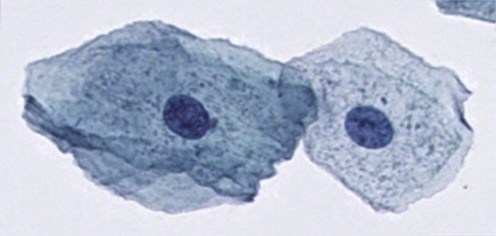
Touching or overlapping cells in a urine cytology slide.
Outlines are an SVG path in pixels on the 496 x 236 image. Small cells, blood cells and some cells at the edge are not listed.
Superficial squamous cell at d="M356 28L338 40L293 58L286 64L278 80V96L286 118L300 128L303 148L314 164L342 182L375 211L398 214L416 201L444 190L456 178L474 140V130L464 116V104L470 96V90L448 68L430 65L386 34L368 28Z"
Superficial squamous cell at d="M26 66L22 88L24 122L34 132L52 140L58 149L73 155L86 176L98 185L126 200H133L152 210L169 214H181L224 204L240 206L254 200L260 182L275 173L278 164L291 158L296 152L303 133L316 118L318 110L313 90L306 80L287 64L271 60L254 48L232 44L224 38H198L184 29L156 20L132 22L76 49L31 62Z"
Cells identified: 2 superficial squamous cells.